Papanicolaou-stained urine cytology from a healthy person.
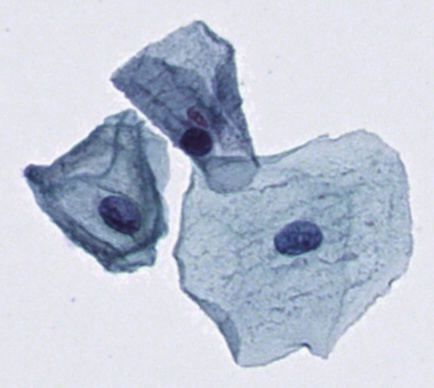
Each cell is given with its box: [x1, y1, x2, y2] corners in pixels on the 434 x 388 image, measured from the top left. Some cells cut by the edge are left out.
- [111, 21, 257, 194]: superficial squamous cell
- [23, 108, 171, 274]: superficial squamous cell
- [171, 130, 413, 368]: superficial squamous cell
Cells identified: 3 superficial squamous cells.